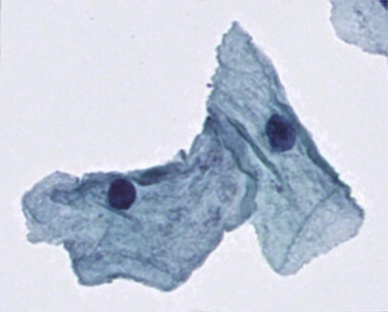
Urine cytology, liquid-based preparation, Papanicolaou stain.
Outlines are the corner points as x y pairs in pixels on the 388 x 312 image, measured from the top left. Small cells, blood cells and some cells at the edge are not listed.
1. Superficial squamous cell: [235 20 222 35 221 44 216 49 217 69 210 81 212 90 205 107 211 116 212 127 221 138 224 148 246 176 241 195 242 218 252 225 262 257 269 269 278 276 291 276 314 258 333 250 340 242 356 238 363 225 362 209 356 198 350 195 352 186 341 182 336 169 322 159 309 130 290 103 285 84 273 62 256 47 252 36]
2. Superficial squamous cell: [262 164 252 150 250 140 238 124 232 120 209 116 191 149 178 153 170 162 156 168 132 170 123 174 88 172 80 178 74 178 66 172 55 172 26 192 20 202 28 224 28 240 35 244 48 242 65 247 70 254 75 276 82 285 100 286 112 280 132 280 157 290 172 292 181 287 204 264 212 250 220 244 225 232 249 221 256 210 264 178]
In this view: 2 superficial squamous cells.